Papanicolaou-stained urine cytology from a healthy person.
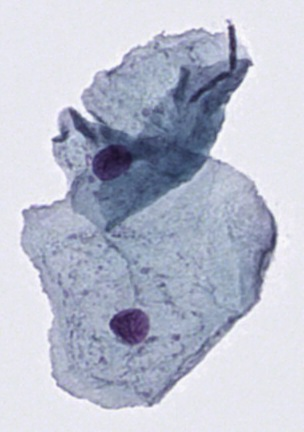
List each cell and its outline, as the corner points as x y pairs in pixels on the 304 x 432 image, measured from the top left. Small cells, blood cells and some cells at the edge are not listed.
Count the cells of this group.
3 superficial squamous cells.
Superficial squamous cell at [231 24 219 32 196 28 180 34 162 34 152 38 146 45 131 49 114 70 102 70 94 76 92 84 83 92 82 100 98 127 96 149 92 155 92 176 96 188 93 195 76 202 80 213 101 227 110 228 176 184 188 180 199 169 222 128 230 96 240 86 252 63 250 54 239 44]
Superficial squamous cell at [51 140 52 155 70 180 68 201 78 214 103 230 114 228 190 179 206 160 206 154 178 146 157 132 147 132 138 138 132 138 111 126 84 117 73 108 66 108 59 114 58 130]
Superficial squamous cell at [159 136 145 136 135 142 121 136 116 137 99 156 96 168 71 184 70 192 64 200 29 206 24 210 24 227 20 236 22 250 40 274 42 290 50 299 54 314 48 332 53 380 64 392 109 410 158 404 178 380 201 363 226 332 258 304 266 271 274 260 278 243 276 220 261 198 256 184 246 174 218 159 206 158 184 150]